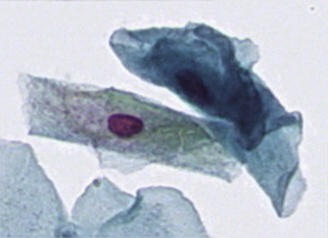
Urine cytology, liquid-based preparation, Papanicolaou stain.
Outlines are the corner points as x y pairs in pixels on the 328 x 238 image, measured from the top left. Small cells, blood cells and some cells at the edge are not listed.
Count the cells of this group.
Cells identified: 2 superficial squamous cells.
- [113 32 109 39 110 49 127 70 140 79 174 91 182 101 198 112 219 121 223 125 222 139 228 153 240 161 257 180 277 213 282 217 290 217 306 193 306 179 300 171 298 160 302 115 298 111 285 109 255 73 254 63 260 56 258 47 247 39 230 39 202 23 190 23 178 29 152 27 120 29]: superficial squamous epithelial cell
- [20 78 24 97 22 107 28 131 38 137 52 137 89 145 100 153 104 168 120 173 136 173 151 163 216 176 224 181 236 181 240 175 244 142 234 127 226 121 199 119 150 101 138 93 114 87 60 83 30 75]: superficial squamous epithelial cell